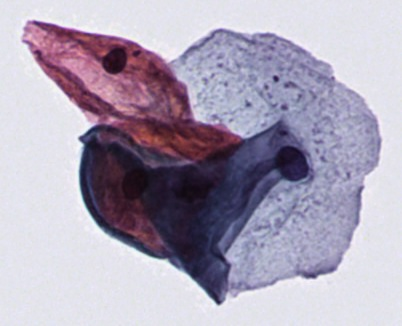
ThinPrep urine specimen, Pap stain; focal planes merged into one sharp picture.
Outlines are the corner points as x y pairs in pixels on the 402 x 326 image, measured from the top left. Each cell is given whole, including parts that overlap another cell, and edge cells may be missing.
Superficial squamous cell at [27 22 25 44 71 97 81 115 90 121 97 135 109 146 127 147 142 163 153 169 180 167 193 162 208 170 224 163 243 145 242 139 221 123 209 125 194 116 185 84 169 71 165 58 144 44 124 36 51 25 36 19]
Superficial squamous cell at [205 32 179 56 159 66 155 71 155 78 170 104 171 125 183 142 184 155 175 162 175 169 186 176 199 213 210 224 210 241 229 264 226 291 237 296 290 278 316 279 338 271 340 261 352 241 362 210 364 179 380 157 379 126 373 108 360 93 336 80 330 64 315 59 277 33 238 35 225 29 211 29]
Superficial squamous cell at [83 134 80 138 83 145 80 191 83 204 95 223 115 240 157 260 180 258 195 262 202 258 209 241 207 228 217 217 209 210 209 202 213 195 225 189 225 183 185 160 155 155 144 143 118 127 99 125]
Superficial squamous cell at [283 119 258 136 227 146 193 166 158 168 150 164 143 169 135 185 134 194 161 241 166 258 177 272 207 293 216 307 223 305 227 293 231 265 225 259 226 253 263 200 297 169 306 156 305 149]
In this view: 4 superficial squamous cells.